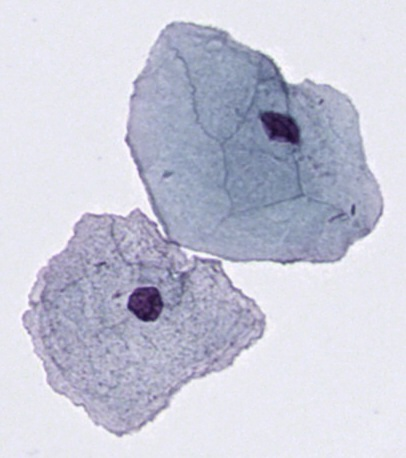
ThinPrep urine specimen, Pap stain; focal planes merged into one sharp picture.
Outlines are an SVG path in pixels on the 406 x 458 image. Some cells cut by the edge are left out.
- d="M165 27L156 39L147 63L133 85L125 139L145 186L149 204L168 238L191 251L211 253L227 261L334 263L342 258L354 242L372 231L383 213L381 189L365 160V149L359 131V115L354 104L329 85L314 81L287 85L272 58L261 51L241 45L219 27L195 25L186 21H175Z": superficial squamous epithelial cell
- d="M137 209L125 217L109 213H87L75 224L67 247L37 273L29 293L31 304L23 314V325L33 340L37 357L43 362L47 382L52 390L67 397L87 413L94 424L114 435H132L170 406L175 393L184 385L199 377L227 369L240 353L257 343L265 333V316L260 307L234 286L217 259L189 257L174 240L160 232L148 216Z": superficial squamous epithelial cell
Cells identified: 2 superficial squamous cells.